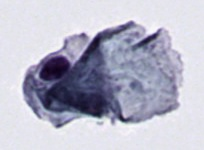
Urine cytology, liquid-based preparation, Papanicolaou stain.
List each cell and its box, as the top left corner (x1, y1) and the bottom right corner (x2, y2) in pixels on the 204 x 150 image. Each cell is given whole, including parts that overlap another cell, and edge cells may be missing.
Superficial squamous cells: x1=41, y1=21, x2=184, y2=124; x1=22, y1=33, x2=124, y2=129
Cells identified: 2 superficial squamous cells.